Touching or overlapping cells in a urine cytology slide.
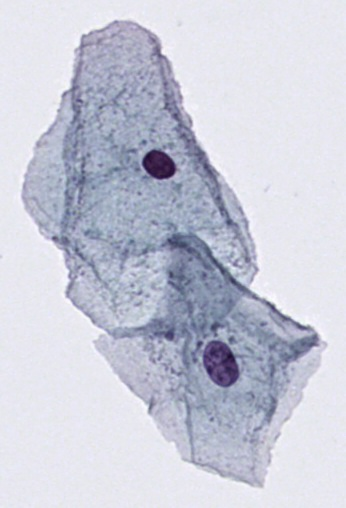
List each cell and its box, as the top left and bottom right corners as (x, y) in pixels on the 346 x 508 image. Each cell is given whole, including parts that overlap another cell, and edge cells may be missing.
1. Superficial squamous cell: (21, 20), (257, 334)
2. Superficial squamous cell: (95, 236), (327, 488)
In this view: 2 superficial squamous cells.